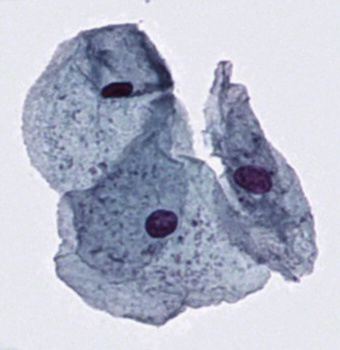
Papanicolaou-stained urine cytology from a healthy person.
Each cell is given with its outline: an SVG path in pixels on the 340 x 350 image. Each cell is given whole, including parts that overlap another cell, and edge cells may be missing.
- d="M83 31L64 41L54 51L49 65L28 91L22 109V138L29 160L53 189L62 195H89L115 205L148 207L160 196L159 173L168 159V144L162 136V129L178 105L173 95L174 81L170 69L147 34L132 23H116Z": superficial squamous cell
- d="M223 61L218 65L216 79L204 106V138L220 165L216 193L219 228L226 239L251 260L268 267L291 283H298L311 274L318 258L316 227L310 204L295 171L282 153L266 139L253 113L247 89L242 83L233 81L231 63Z": superficial squamous cell
- d="M177 101L162 110L148 129L124 149L110 171L97 184L89 189L66 193L58 203L56 215L60 247L54 255V271L61 282L73 288L95 309L153 327L166 324L186 309L240 301L267 284L272 273L266 252L251 231L246 217L215 170L195 153L194 138L186 111Z": superficial squamous cell
3 superficial squamous cells.